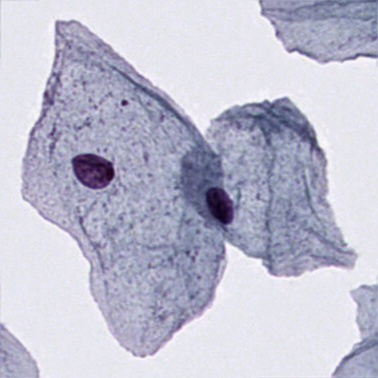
Papanicolaou-stained urine cytology from a healthy person.
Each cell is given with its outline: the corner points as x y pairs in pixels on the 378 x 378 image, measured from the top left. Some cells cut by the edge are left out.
Superficial squamous cell at [64 19 58 22 55 28 53 69 45 85 40 117 29 133 23 157 21 193 23 199 35 207 43 219 63 228 77 241 79 249 91 265 91 294 113 337 135 356 149 357 164 347 181 328 205 313 213 304 215 291 225 273 227 253 223 224 231 213 231 204 221 186 221 163 217 153 203 140 193 121 175 99 145 79 131 63 93 35 79 21]
Superficial squamous cell at [216 116 205 133 205 139 200 140 183 157 179 168 181 191 191 207 205 221 219 229 229 244 251 258 261 260 266 270 275 277 298 277 322 267 353 268 357 254 343 239 335 223 333 209 327 201 327 158 318 145 313 127 292 100 279 97 273 101 235 105]
2 superficial squamous cells.